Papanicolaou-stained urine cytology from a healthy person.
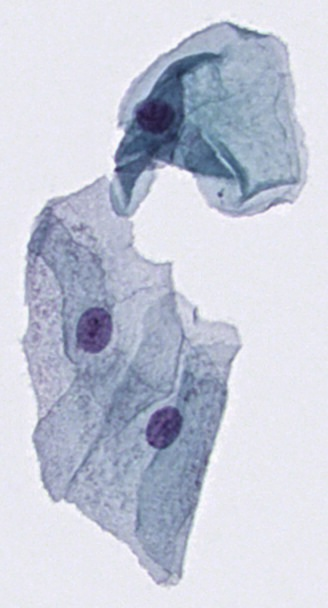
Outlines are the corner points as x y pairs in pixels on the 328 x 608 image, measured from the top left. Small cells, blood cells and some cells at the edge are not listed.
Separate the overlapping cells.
3 superficial squamous cells.
- [277 37 245 29 232 21 223 21 186 37 143 70 117 112 117 125 122 137 114 158 109 200 119 218 132 221 138 217 146 204 156 175 160 171 191 171 202 198 228 220 271 211 284 203 299 199 307 174 305 137 296 116 295 90 287 51]: superficial squamous cell
- [106 177 69 196 58 196 49 200 32 224 26 252 24 298 28 308 28 327 22 338 22 348 26 354 28 373 40 414 32 442 37 450 42 482 54 500 67 499 76 474 101 442 138 421 171 397 184 342 180 299 174 292 171 264 152 262 137 251 134 229 129 220 134 208 115 182]: superficial squamous cell
- [177 292 170 292 148 308 142 322 142 334 136 353 97 417 88 424 86 447 80 462 53 495 56 500 69 500 100 528 126 542 150 578 164 588 176 586 182 578 184 554 194 514 200 501 210 454 228 404 228 378 232 362 242 347 239 332 228 322 202 317 193 304]: superficial squamous cell